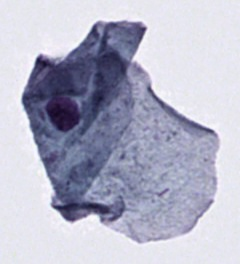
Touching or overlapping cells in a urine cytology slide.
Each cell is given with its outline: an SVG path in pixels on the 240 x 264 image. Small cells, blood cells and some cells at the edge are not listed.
- d="M142 22H98L86 40L62 60H56L48 54L36 58L22 94V104L28 113L38 154L54 188V206L81 199L104 168L109 154L130 123L132 95L128 85V68L146 32V26Z": superficial squamous cell
- d="M108 56L96 68L91 90L85 100L82 124L68 140L64 162L54 180L52 206L70 222L96 216L104 226L137 242H157L185 234L211 207L216 196V154L220 148V138L214 130L188 120L157 97L152 91L150 76L142 66L132 60L122 61Z": superficial squamous cell
In this view: 2 superficial squamous cells.